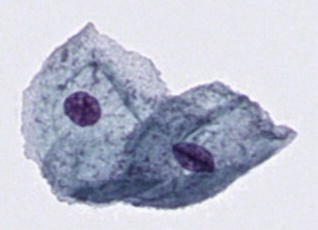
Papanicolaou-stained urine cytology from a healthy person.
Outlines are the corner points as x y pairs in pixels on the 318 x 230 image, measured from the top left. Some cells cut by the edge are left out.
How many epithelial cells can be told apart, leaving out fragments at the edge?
Cells identified: 2 superficial squamous cells.
1. Superficial squamous epithelial cell: [91 22 52 53 26 87 21 106 21 127 25 156 42 171 50 192 64 204 99 209 125 203 179 172 185 164 187 138 205 125 218 121 219 117 206 104 174 98 148 57 97 31]
2. Superficial squamous epithelial cell: [297 133 289 127 276 126 264 108 241 93 229 89 225 83 215 81 203 84 181 95 167 97 151 117 137 127 125 145 114 176 100 185 78 190 69 199 60 198 89 205 107 205 123 201 135 207 154 209 190 207 225 191 233 181 289 145]